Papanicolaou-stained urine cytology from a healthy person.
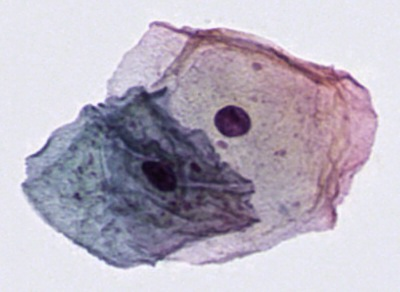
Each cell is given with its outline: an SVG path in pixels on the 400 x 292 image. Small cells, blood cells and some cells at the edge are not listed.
Superficial squamous epithelial cell at d="M152 22L139 43L126 52L119 68L106 86L108 100L104 105L106 124L116 144L112 154V170L125 200L134 234L154 250L158 260L191 264H227L242 257L265 252L282 240L304 232L332 229L338 221V204L349 194L354 176L365 165L372 150L378 114L372 106L370 92L351 74L332 66L301 60L281 49L278 44L251 33L229 28L199 30L173 25L163 20Z"
Superficial squamous epithelial cell at d="M138 90L120 98H110L102 104H90L82 109L74 122L54 131L45 147L26 159L28 174L22 186V193L46 224L96 258L117 268H135L140 264H154L161 260H187L194 255L198 246L218 244L244 231L254 222L255 216L250 184L217 155L209 140L202 134L182 126L158 100Z"
Cells identified: 2 superficial squamous cells.